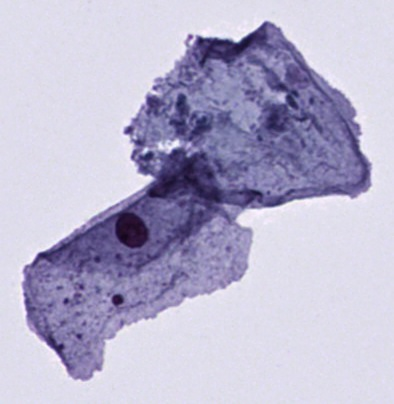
Papanicolaou-stained urine cytology from a healthy person.
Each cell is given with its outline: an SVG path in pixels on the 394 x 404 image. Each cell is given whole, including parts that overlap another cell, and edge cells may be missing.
- d="M129 129L130 153L137 166L162 185L182 188L226 206L257 211L270 210L310 200L357 197L370 192L375 185L372 167L363 151L359 136L360 124L351 110L347 93L316 71L294 43L267 20H262L253 31L237 40L191 34L173 65L154 86Z": superficial squamous epithelial cell
- d="M203 158L181 150L172 153L165 170L153 183L90 219L53 248L41 252L26 268L23 274V300L27 326L60 357L70 377L84 382L98 373L105 359V342L123 326L151 318L189 296L216 292L239 280L245 273L253 231L237 221L238 209L224 202L215 176Z": superficial squamous epithelial cell
In this view: 2 superficial squamous cells.